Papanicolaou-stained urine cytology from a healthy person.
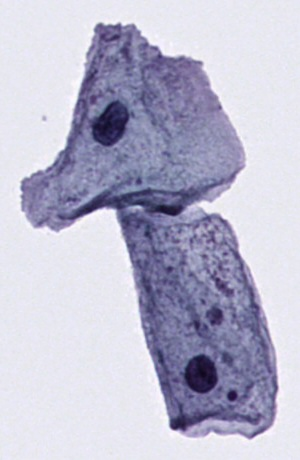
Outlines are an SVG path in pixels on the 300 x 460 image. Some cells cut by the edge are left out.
- d="M201 63L187 56L168 58L162 55L133 24H97L92 44L86 54L84 78L68 142L50 168L28 175L20 184V206L31 224L62 230L92 210L100 208H142L153 214H177L199 202H211L226 192L244 167L246 156L239 136L210 89V82Z": superficial squamous epithelial cell
- d="M146 190L118 207V222L138 292L140 322L146 346L166 400L169 425L172 430L193 438L209 434H237L254 438L269 429L276 420L278 365L262 300L250 268L240 254L238 239L230 222L221 215L205 212L177 196Z": superficial squamous epithelial cell
Cells identified: 2 superficial squamous cells.